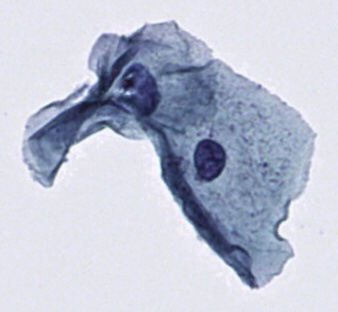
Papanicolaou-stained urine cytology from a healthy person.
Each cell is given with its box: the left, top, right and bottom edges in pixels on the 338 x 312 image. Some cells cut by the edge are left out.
- left=21, top=20, right=219, bottom=188: superficial squamous epithelial cell
- left=143, top=60, right=315, bottom=288: superficial squamous epithelial cell
In this view: 2 superficial squamous cells.